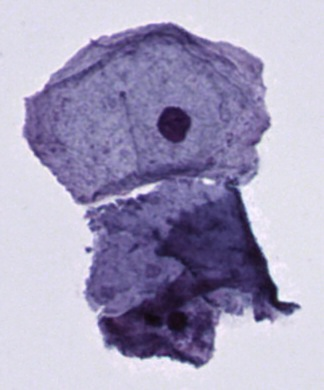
Urine cytology, liquid-based preparation, Papanicolaou stain.
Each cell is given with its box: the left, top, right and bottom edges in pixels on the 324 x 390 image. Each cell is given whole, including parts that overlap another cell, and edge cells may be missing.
1. Superficial squamous cell: left=22, top=23, right=270, bottom=205
2. Superficial squamous cell: left=84, top=175, right=298, bottom=327
3. Superficial squamous cell: left=98, top=279, right=220, bottom=367
3 superficial squamous cells.